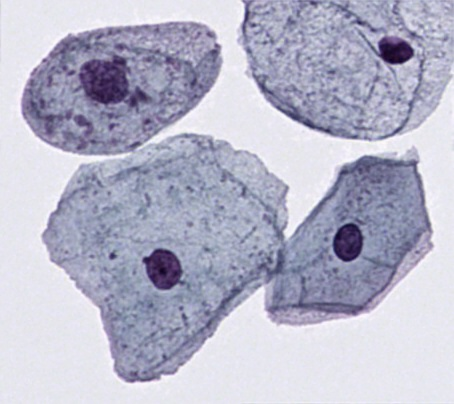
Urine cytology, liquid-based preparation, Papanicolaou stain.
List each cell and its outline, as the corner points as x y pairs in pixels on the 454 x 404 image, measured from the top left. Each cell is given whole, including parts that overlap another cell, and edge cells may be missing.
1. Superficial squamous epithelial cell: [219 40 214 31 198 22 105 26 73 32 53 46 27 80 21 97 23 118 41 140 65 152 88 156 114 156 131 151 179 121 201 102 219 76 223 60]
2. Superficial squamous epithelial cell: [415 150 405 156 390 152 365 154 338 168 334 181 319 204 297 226 281 250 277 267 263 293 265 312 271 321 280 326 313 326 367 314 379 306 393 287 432 250 433 229 425 204 425 188 417 171 418 155]
3. Superficial squamous epithelial cell: [252 152 237 150 224 140 205 134 171 136 121 158 84 163 73 174 57 208 51 212 41 236 55 264 71 276 79 290 101 311 101 322 109 338 115 374 124 381 153 382 162 376 176 373 217 330 219 322 231 310 273 280 280 271 285 249 285 228 289 222 285 206 289 189 284 181]
In this view: 3 superficial squamous cells.